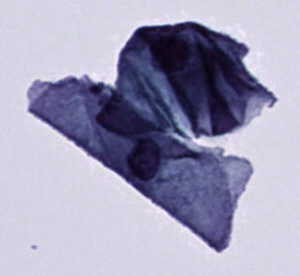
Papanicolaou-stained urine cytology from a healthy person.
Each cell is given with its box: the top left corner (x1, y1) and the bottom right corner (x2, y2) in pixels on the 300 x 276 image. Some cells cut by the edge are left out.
Superficial squamous cells: x1=95, y1=21, x2=277, y2=139; x1=26, y1=76, x2=254, y2=253
Cells identified: 2 superficial squamous cells.